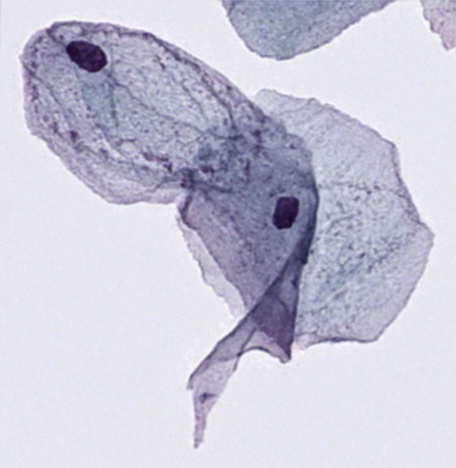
Urine cytology, liquid-based preparation, Papanicolaou stain.
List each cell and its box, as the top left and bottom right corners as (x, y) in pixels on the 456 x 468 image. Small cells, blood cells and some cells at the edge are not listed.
Superficial squamous cells: (20, 21), (316, 243); (176, 88), (434, 362)
In this view: 2 superficial squamous cells.